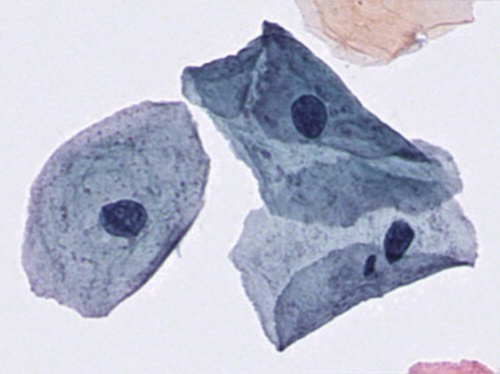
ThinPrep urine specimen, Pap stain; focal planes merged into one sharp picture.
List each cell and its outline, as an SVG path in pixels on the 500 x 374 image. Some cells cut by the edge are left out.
1. Superficial squamous cell: d="M181 75L182 95L209 112L216 127L228 139L235 156L247 164L256 176L264 205L278 218L327 227H348L362 215L376 209L392 207L406 215L421 214L442 205L460 192V173L454 159L444 149L419 139L410 141L374 117L360 105L324 61L319 60L278 24L266 23L262 27L260 37L236 54L200 67L186 68Z"
2. Superficial squamous cell: d="M182 102L144 101L124 108L81 131L53 152L32 184L28 221L22 244V266L34 294L54 299L88 319H101L117 304L137 292L180 243L202 210L210 173V157L202 146L190 111Z"
3. Superficial squamous cell: d="M453 191L440 183L394 175L352 153H332L305 168L276 203L260 207L247 215L242 235L230 252L232 264L240 272L242 287L259 317L266 337L276 348L286 349L294 341L304 338L363 301L381 297L394 288L420 281L440 271L474 265L478 259L476 230L459 204L453 200Z"
3 superficial squamous cells.